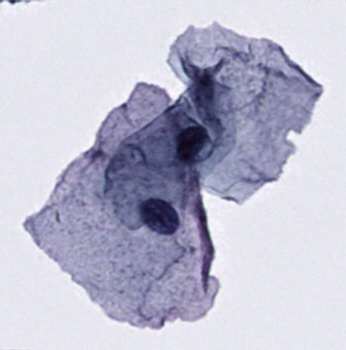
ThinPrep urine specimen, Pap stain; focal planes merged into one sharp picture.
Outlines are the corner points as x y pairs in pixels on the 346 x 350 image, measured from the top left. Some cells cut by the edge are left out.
Superficial squamous epithelial cell at [323 85 302 68 293 65 278 44 272 41 249 40 217 24 218 21 207 27 190 24 176 39 167 57 176 75 186 85 185 92 159 119 131 134 122 143 107 169 106 197 115 203 115 215 128 229 138 229 155 217 181 221 186 218 190 194 194 190 207 192 232 204 250 201 263 185 274 183 280 178 282 168 290 161 294 151 289 133 295 131 301 135 320 101 324 91]
Superficial squamous epithelial cell at [142 80 128 100 117 106 102 124 95 144 63 169 50 198 38 213 25 219 23 227 37 249 52 259 101 313 109 319 121 320 131 327 158 329 162 323 173 320 193 323 207 314 212 308 219 282 210 276 216 260 216 250 201 197 201 179 192 146 176 120 168 93 152 85 151 81]
Cells identified: 2 superficial squamous cells.